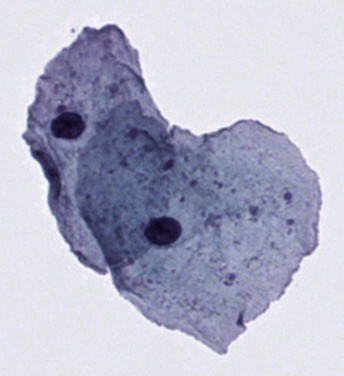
ThinPrep urine specimen, Pap stain; focal planes merged into one sharp picture.
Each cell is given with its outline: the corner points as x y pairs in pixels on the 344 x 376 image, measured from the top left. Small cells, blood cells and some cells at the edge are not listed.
1. Superficial squamous epithelial cell: [111 23 97 31 83 29 72 45 58 51 36 80 35 94 29 104 27 127 23 132 30 150 37 156 48 177 47 200 57 230 71 251 89 268 101 275 134 264 150 249 167 215 170 181 175 164 174 149 167 135 170 123 162 118 148 92 137 50 124 31]
2. Superficial squamous epithelial cell: [132 99 105 116 84 148 77 176 79 210 101 249 121 296 131 302 146 319 204 344 212 352 225 355 228 347 246 332 246 323 261 318 269 303 279 300 285 287 294 278 301 260 311 255 316 248 322 186 316 173 287 135 273 132 261 121 246 119 204 134 155 120 144 114 137 100]
In this view: 2 superficial squamous cells.